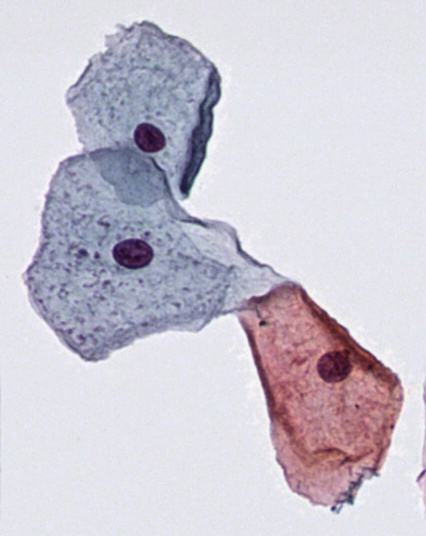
ThinPrep urine specimen, Pap stain; focal planes merged into one sharp picture.
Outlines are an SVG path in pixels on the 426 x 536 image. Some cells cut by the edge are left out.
1. Superficial squamous epithelial cell: d="M149 20L131 26H119L109 35L106 49L89 60L84 74L65 96V102L75 119L77 136L87 150L89 160L118 198L133 206H150L170 198L178 202L185 200L203 163L213 132V106L221 96V78L217 68L196 47L179 36L165 34Z"
2. Superficial squamous epithelial cell: d="M23 276L29 292V302L37 315L66 347L89 362H101L112 351L125 347L137 338L159 334L165 330L195 332L201 330L213 318L227 312L257 310L283 281L270 266L243 250L233 226L219 220L195 218L185 212L169 195V184L163 170L133 146H105L85 154H75L59 164L49 184L41 214L38 250Z"
3. Superficial squamous epithelial cell: d="M280 278L267 292L247 298L238 308L237 318L244 328L251 358L263 386L271 423V444L288 486L311 504L340 508L351 504L361 484L377 476L385 464L393 430L405 403V392L396 373L357 344L345 326L312 301L301 285Z"
Cells identified: 3 superficial squamous cells.